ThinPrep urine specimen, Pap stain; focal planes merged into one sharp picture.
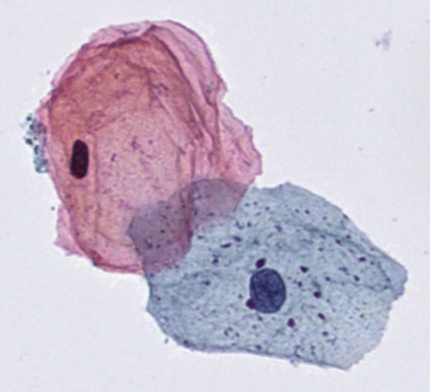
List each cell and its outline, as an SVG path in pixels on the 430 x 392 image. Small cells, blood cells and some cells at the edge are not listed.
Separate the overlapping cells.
In this view: 2 superficial squamous cells.
1. Superficial squamous cell: d="M173 20L127 22L105 26L64 61L53 78L48 95L35 110V122L42 130L37 142L36 166L50 176L60 201L56 243L65 254L84 256L102 271L114 274H141L146 278H154L173 269L189 254L199 228L219 226L232 219L248 188L259 178L263 168V160L253 142L251 128L240 121L223 102L227 87L207 44L200 35Z"
2. Superficial squamous cell: d="M133 220L131 238L138 254L139 270L149 284L147 310L170 339L193 352L259 354L287 360L293 364H313L323 368L349 370L381 342L387 328L391 305L403 294L407 283L405 268L378 249L335 204L294 184H280L273 188H251L233 178H201L172 197L147 207Z"